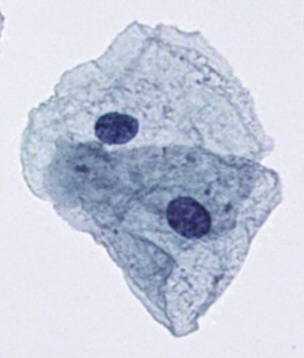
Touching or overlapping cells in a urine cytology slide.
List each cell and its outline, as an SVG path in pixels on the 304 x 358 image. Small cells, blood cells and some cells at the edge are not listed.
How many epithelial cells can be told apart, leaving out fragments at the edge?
2 superficial squamous cells.
- d="M133 23L115 38L101 57L78 65L62 75L53 95L31 110L20 141L24 179L35 195L52 201L61 216L79 229H108L119 222L136 202L145 200L162 203L177 226L189 230L194 218L216 219L248 193L261 161L273 150L274 142L264 133L249 93L226 59L196 31H179L169 25L148 27L142 23Z": superficial squamous cell
- d="M59 146L46 174L48 198L57 212L70 225L87 232L106 249L114 263L122 269L130 291L147 308L148 313L174 337H187L196 332L206 311L239 273L255 235L281 202L284 189L277 172L254 159L222 155L203 145L190 143H138L109 147L99 141H67Z": superficial squamous cell